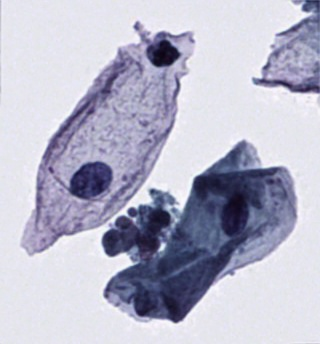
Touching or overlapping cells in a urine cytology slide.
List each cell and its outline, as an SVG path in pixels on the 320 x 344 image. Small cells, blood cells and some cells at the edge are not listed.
Urothelial cell at d="M192 35L173 36L159 32L153 36L146 48L149 62L164 70L174 67L192 52Z"
Superficial squamous cell at d="M181 61L160 63L148 48L138 44H125L118 50L115 58L101 71L85 97L78 102L47 144L36 175V206L20 240L23 249L30 254H38L64 236L98 228L138 192L152 172L176 120L180 78L184 74Z"
Superficial squamous cell at d="M289 172L285 168L274 166L198 176L192 185L183 214L169 234L168 242L161 254V233L166 225V218L158 209L146 210L142 218V228L130 250L134 264L110 278L104 290L107 303L138 322H182L224 274L262 260L288 238L298 218V201Z"
Cells identified: 2 superficial squamous cells and 1 urothelial cell.